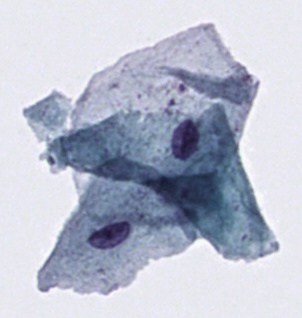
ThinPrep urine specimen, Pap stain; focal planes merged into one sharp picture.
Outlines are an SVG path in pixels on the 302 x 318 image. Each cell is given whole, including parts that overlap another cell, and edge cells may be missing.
Superficial squamous epithelial cell at d="M96 74L75 105L71 119L73 130L57 142V152L66 166L81 173L133 181L146 186L163 202L185 215L225 259L256 261L279 249L277 240L259 210L239 157L241 135L259 83L243 65L231 57L213 24L203 23L185 29L153 47L129 53L109 69Z"
Superficial squamous epithelial cell at d="M212 188L202 181L164 175L129 157H112L98 166L91 175H80L77 180V207L64 225L47 263L41 267L37 277V289L41 292L69 289L79 293L109 295L127 287L147 263L176 255L197 240L201 233V201L212 195Z"
2 superficial squamous cells.